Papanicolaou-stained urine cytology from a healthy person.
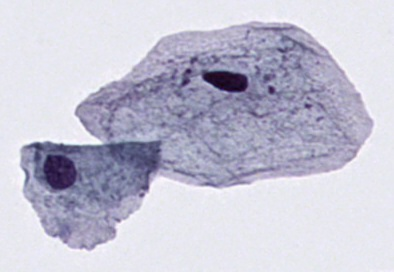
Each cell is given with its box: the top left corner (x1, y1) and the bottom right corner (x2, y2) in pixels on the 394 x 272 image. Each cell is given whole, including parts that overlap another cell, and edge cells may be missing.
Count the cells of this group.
Cells identified: 2 superficial squamous cells.
Superficial squamous cells: x1=75, y1=22, x2=373, y2=188; x1=19, y1=142, x2=161, y2=250